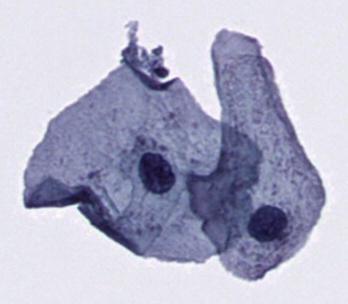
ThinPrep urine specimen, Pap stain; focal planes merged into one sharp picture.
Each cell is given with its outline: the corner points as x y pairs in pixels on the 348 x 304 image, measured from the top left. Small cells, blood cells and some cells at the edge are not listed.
1. Superficial squamous cell: [224 28 215 36 211 49 214 86 222 111 218 131 218 157 210 173 191 178 188 184 188 200 194 214 200 218 203 233 219 254 220 264 234 277 246 282 258 282 269 271 289 261 304 248 322 215 328 195 321 174 308 160 297 139 276 82 274 68 264 58 260 42 252 36]
2. Superficial squamous cell: [121 64 98 86 94 86 89 93 51 120 24 171 22 201 28 208 60 208 76 204 90 224 140 257 156 258 162 262 202 264 229 247 244 231 260 172 259 150 252 140 206 114 179 78 158 78 136 67]
In this view: 2 superficial squamous cells.